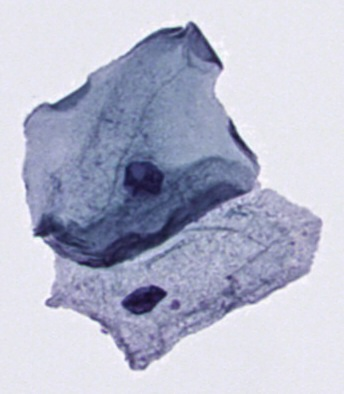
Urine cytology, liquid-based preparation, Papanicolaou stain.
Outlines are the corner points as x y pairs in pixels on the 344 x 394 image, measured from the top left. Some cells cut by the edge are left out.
Superficial squamous cell at [198 26 190 23 185 27 159 30 128 51 124 57 96 69 78 91 56 103 39 105 24 121 26 153 22 177 32 215 32 231 59 255 93 267 118 264 160 244 208 211 230 199 240 197 255 187 260 163 238 135 234 123 214 94 214 84 222 72 222 61]
Superficial squamous cell at [321 220 271 189 255 185 245 187 225 172 216 171 212 163 204 163 188 169 185 176 194 179 208 172 211 174 188 187 181 199 164 213 150 215 137 207 116 209 70 238 58 251 58 257 54 261 54 285 46 303 54 309 74 309 94 319 111 334 125 355 130 369 144 371 186 336 211 326 230 311 243 305 258 303 307 274 312 268 322 233]
Cells identified: 2 superficial squamous cells.